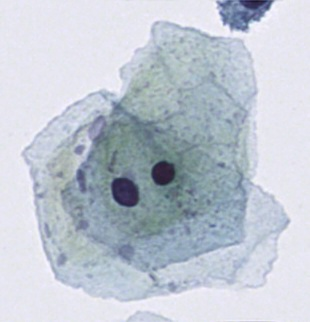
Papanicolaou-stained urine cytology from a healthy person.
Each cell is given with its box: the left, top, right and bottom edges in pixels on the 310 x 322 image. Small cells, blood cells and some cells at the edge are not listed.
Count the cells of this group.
Cells identified: 2 superficial squamous cells.
Superficial squamous cells: left=63, top=21, right=257, bottom=273; left=23, top=101, right=289, bottom=301